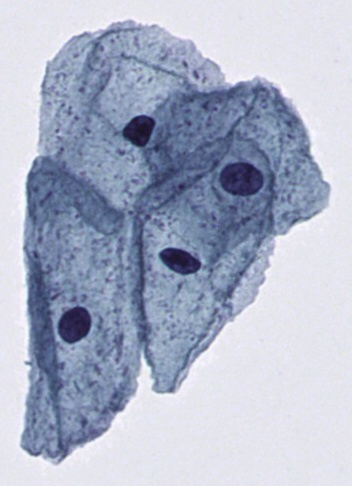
ThinPrep urine specimen, Pap stain; focal planes merged into one sharp picture.
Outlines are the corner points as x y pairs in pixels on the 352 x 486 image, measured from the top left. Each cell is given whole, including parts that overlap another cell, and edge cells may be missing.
1. Superficial squamous epithelial cell: [127 19 114 23 100 33 84 33 70 39 49 63 40 93 38 153 52 171 59 190 82 219 105 233 116 230 124 223 136 223 165 204 181 186 211 169 220 157 224 139 238 114 236 101 229 86 224 83 221 71 216 64 198 52 194 43 188 39 174 37 156 25 140 25]
2. Superficial squamous epithelial cell: [261 77 212 93 179 93 160 107 154 121 154 133 150 143 152 178 134 206 134 215 139 223 156 217 168 218 181 242 205 258 214 259 244 239 280 236 323 210 330 199 330 187 312 157 306 126 294 103 283 96 275 84]
3. Superficial squamous epithelial cell: [228 137 202 145 156 176 139 196 130 220 132 272 136 287 136 306 142 326 142 349 149 366 152 389 158 393 169 395 177 390 187 377 196 357 214 341 226 323 254 301 266 277 274 251 276 228 270 178 247 161 231 157]
4. Superficial squamous epithelial cell: [40 157 30 170 26 185 28 207 24 225 24 263 28 281 30 387 26 397 26 417 20 443 22 449 29 454 44 457 52 463 60 463 74 449 100 437 110 427 116 413 135 395 142 365 142 348 148 335 148 321 144 305 144 263 136 239 135 219 114 209 93 184 78 174 68 172 60 163]
Cells identified: 4 superficial squamous cells.